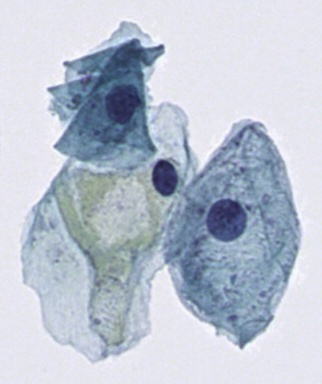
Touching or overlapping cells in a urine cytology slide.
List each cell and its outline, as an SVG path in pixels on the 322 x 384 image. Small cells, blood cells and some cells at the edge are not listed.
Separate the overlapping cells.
Cells identified: 3 superficial squamous cells.
Superficial squamous epithelial cell at d="M132 21L123 22L107 41L65 62V79L62 83L49 87L53 93L49 110L59 117L62 126L61 139L53 148L64 157L98 168L128 172L143 165L157 153L147 125L153 100L146 82L153 73L154 63L164 55V46L154 42Z"
Superficial squamous epithelial cell at d="M169 102L156 104L151 108L109 103L97 108L92 114L93 130L79 143L42 199L32 207L23 227L21 276L41 299L43 324L59 343L77 349L93 362H101L109 356L129 351L149 334V297L155 274L165 264L179 258L203 227L205 203L197 182L201 164L189 140L187 114Z"
Superficial squamous epithelial cell at d="M256 120H239L234 123L223 144L214 151L203 170L186 188L181 208L169 226L163 244V256L182 305L195 318L211 324L218 333L237 346L249 344L270 324L289 284L301 246V224L293 201L287 168L267 128Z"